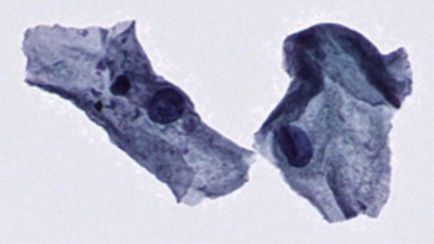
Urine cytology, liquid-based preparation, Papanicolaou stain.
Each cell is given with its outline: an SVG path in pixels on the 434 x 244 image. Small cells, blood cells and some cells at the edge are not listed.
Superficial squamous epithelial cell at d="M28 30L23 39V50L27 58L26 83L65 98L81 108L88 117L106 129L112 143L168 185L180 203L195 206L207 198L227 195L247 182L255 154L206 125L195 110L191 98L181 88L154 73L139 44L133 20H123L112 28H65L52 24L35 26Z"
Superficial squamous epithelial cell at d="M311 26L284 40L283 68L290 76L291 84L270 117L254 134L251 145L263 158L275 165L285 182L298 195L312 203L327 221L342 222L355 216L374 218L389 199V136L393 126V114L408 94L410 86L392 76L375 48L361 34L340 24Z"
2 superficial squamous cells.